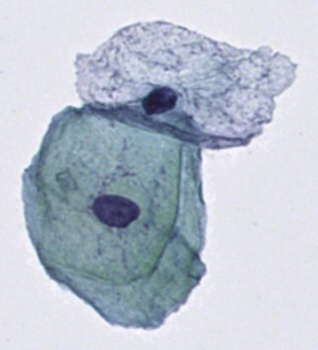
Papanicolaou-stained urine cytology from a healthy person.
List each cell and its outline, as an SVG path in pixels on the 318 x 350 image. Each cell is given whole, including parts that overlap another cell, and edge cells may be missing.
Superficial squamous epithelial cell at d="M75 59V88L87 109L123 125L149 129L209 149H232L251 143L275 113V97L288 88L297 74V68L289 57L276 53L269 47L253 51L239 49L167 21L133 23L115 31L95 51L81 53Z"
Superficial squamous epithelial cell at d="M65 107L52 119L37 155L23 175L21 194L29 237L49 277L90 304L106 322L127 329L153 331L184 305L207 270L201 257L207 237V205L201 180V145L195 127L185 117H174L165 121L153 120L135 105L95 103L81 107Z"
2 superficial squamous cells.